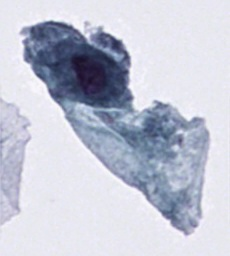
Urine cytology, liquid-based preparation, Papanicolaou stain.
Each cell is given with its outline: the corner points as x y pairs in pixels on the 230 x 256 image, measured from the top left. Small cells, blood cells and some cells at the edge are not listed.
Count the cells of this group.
In this view: 2 superficial squamous cells.
1. Superficial squamous epithelial cell: [22 29 25 61 63 107 83 104 95 108 116 108 133 101 129 90 131 60 127 50 116 39 103 32 99 41 90 44 73 26 63 22 41 22]
2. Superficial squamous epithelial cell: [65 105 68 120 78 139 97 160 146 196 163 214 171 229 192 239 202 213 200 188 210 146 210 132 202 118 181 114 175 105 162 99 148 99 138 109 117 117 113 117 111 109 81 111 74 106]